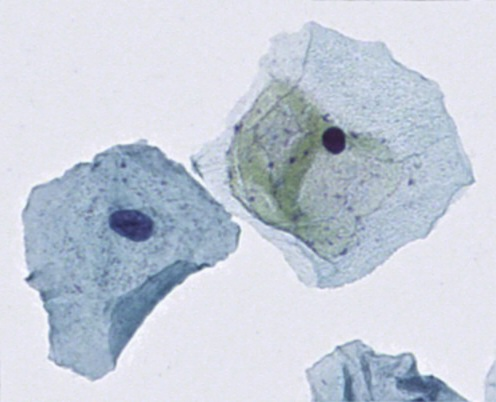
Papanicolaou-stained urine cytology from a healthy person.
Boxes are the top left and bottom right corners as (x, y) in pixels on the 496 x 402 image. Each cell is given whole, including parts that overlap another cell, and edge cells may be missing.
Superficial squamous epithelial cell at (190, 21), (474, 289)
Superficial squamous epithelial cell at (22, 141), (242, 380)
In this view: 2 superficial squamous cells.